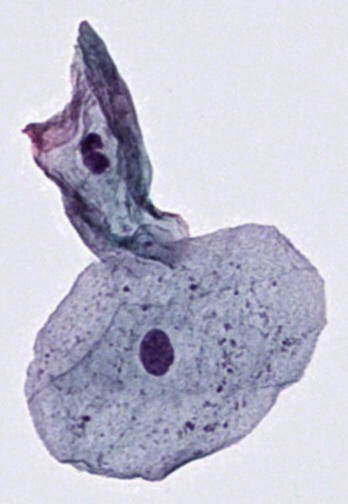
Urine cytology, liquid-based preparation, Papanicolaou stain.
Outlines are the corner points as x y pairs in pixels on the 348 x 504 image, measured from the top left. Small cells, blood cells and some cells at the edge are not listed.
- [83 20 78 28 78 40 70 66 70 78 74 88 70 104 46 121 29 124 24 128 24 134 32 144 32 160 48 178 60 186 67 218 84 244 102 260 134 256 178 268 184 260 188 226 180 216 160 210 150 200 152 166 144 150 142 131 136 118 132 96 101 38 91 24]: superficial squamous epithelial cell
- [274 227 268 224 242 224 204 236 176 238 161 226 149 224 135 233 123 249 92 262 83 269 64 300 56 306 34 338 34 360 28 365 24 384 32 422 52 456 78 470 110 478 162 480 176 468 196 458 237 443 268 414 281 389 304 376 316 342 328 320 324 282 313 265]: superficial squamous epithelial cell
In this view: 2 superficial squamous cells.